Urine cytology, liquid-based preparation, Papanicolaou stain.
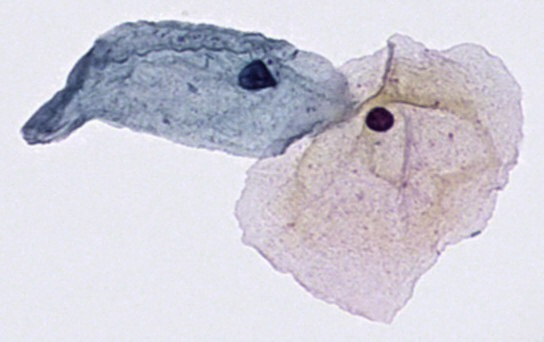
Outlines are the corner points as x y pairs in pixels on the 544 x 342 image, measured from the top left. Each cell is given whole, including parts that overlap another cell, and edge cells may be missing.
1. Superficial squamous cell: [22 137 33 145 61 141 87 121 100 119 114 127 126 127 138 133 166 137 190 147 261 159 274 157 300 138 341 123 353 115 358 105 346 77 332 63 317 53 302 51 288 41 269 39 258 33 244 33 215 25 193 25 173 19 134 21 110 29 97 38 93 47 71 71 65 88 29 119 22 130]
2. Superficial squamous cell: [480 45 461 43 446 50 434 51 397 33 387 41 382 51 346 61 341 68 334 70 317 90 308 133 302 138 280 141 266 157 250 165 242 193 234 205 234 215 240 223 243 241 258 251 274 269 289 274 308 292 324 302 376 323 390 323 411 298 417 281 438 261 444 247 476 237 484 230 494 213 496 193 507 185 510 172 518 161 523 123 520 85 510 75 506 65]
Cells identified: 2 superficial squamous cells.